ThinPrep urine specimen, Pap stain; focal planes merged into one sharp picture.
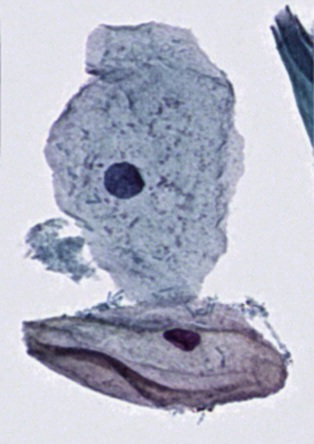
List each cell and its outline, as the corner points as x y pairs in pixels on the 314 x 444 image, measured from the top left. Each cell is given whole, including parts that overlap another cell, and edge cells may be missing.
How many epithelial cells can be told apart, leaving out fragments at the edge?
In this view: 2 superficial squamous cells.
1. Superficial squamous cell: [100 26 91 33 87 41 85 70 89 73 89 82 72 97 52 126 43 151 45 160 53 171 55 201 64 213 76 221 87 238 94 260 111 274 127 300 145 306 178 306 197 296 203 280 227 250 225 222 231 198 245 168 245 144 241 134 235 130 233 86 226 75 206 57 187 28 159 22 146 22 137 26]
2. Superficial squamous cell: [289 376 287 352 257 332 247 322 241 308 201 298 175 296 134 306 103 304 72 316 29 321 23 327 23 340 30 355 61 376 105 396 173 414 207 414 221 404 267 398 277 394]